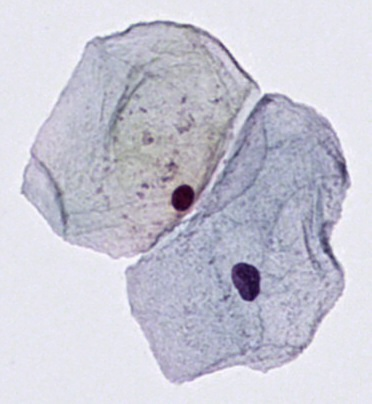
Papanicolaou-stained urine cytology from a healthy person.
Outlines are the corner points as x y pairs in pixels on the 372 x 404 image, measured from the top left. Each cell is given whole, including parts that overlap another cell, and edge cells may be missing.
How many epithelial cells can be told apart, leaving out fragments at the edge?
Cells identified: 2 superficial squamous cells.
- [196 26 165 20 143 22 116 34 94 38 86 44 75 72 36 134 30 152 32 158 22 176 24 198 34 205 52 230 65 241 114 258 143 254 173 231 195 208 203 212 216 212 228 200 226 197 215 198 210 193 230 158 238 152 242 131 254 113 261 91 255 79 242 70 224 45]: superficial squamous epithelial cell
- [284 94 264 94 257 101 248 118 242 122 220 172 208 190 200 196 198 210 179 229 159 239 142 258 126 268 126 294 133 318 145 334 161 372 174 383 183 384 230 366 246 366 258 372 284 366 305 351 320 322 344 292 344 269 330 245 332 230 340 220 344 197 350 187 350 175 342 146 326 118]: superficial squamous epithelial cell